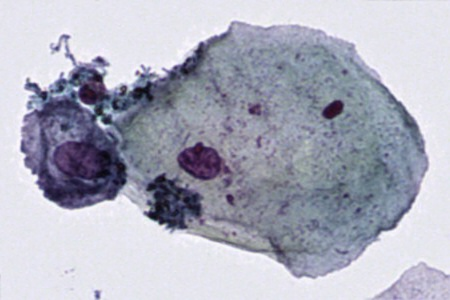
ThinPrep urine specimen, Pap stain; focal planes merged into one sharp picture.
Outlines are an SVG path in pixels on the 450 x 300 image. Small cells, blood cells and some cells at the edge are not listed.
1. Superficial squamous epithelial cell: d="M235 22L223 34L201 42L167 78L156 82L145 81L135 88L136 106L120 113L113 123L119 147V170L123 192L129 200L145 210L147 218L167 228L266 254L284 265L297 278H320L350 265L381 233L395 228L419 193V186L429 164L423 137L412 115L388 91L376 71L361 60L351 43L305 26H252Z"
2. Superficial squamous epithelial cell: d="M25 117L19 148L23 152L25 167L36 176L46 199L66 210H79L119 196L127 178L123 161L112 138L102 131L90 111L85 110L75 99L62 96L49 101L45 108Z"
2 superficial squamous cells.